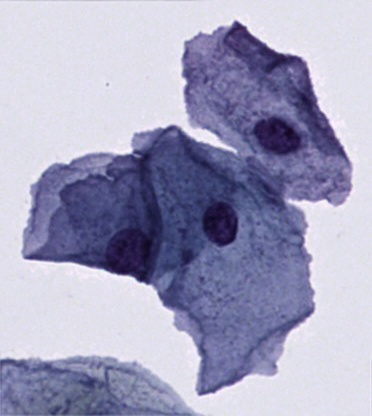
ThinPrep urine specimen, Pap stain; focal planes merged into one sharp picture.
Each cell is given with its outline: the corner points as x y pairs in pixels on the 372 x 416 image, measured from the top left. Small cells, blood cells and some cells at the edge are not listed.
- [185 43 181 67 186 84 184 104 190 124 194 128 214 133 224 144 238 150 253 180 271 196 282 200 287 198 302 202 342 204 352 189 352 163 328 119 318 108 310 70 300 56 270 50 238 22 222 26 213 34 199 34]: superficial squamous epithelial cell
- [49 167 30 190 32 210 22 238 24 258 44 262 75 262 105 268 123 276 132 276 141 282 152 282 162 252 162 214 152 180 141 157 96 152 81 156 71 164 54 164]: superficial squamous epithelial cell
- [143 130 135 133 132 138 132 150 138 158 138 184 141 193 136 209 136 221 148 243 152 283 159 300 174 313 175 326 190 336 200 356 196 394 206 396 233 385 248 374 273 376 278 372 278 360 288 332 303 323 314 312 316 306 314 291 310 286 312 256 304 246 308 230 304 212 288 204 277 180 249 158 202 144 176 126]: superficial squamous epithelial cell
Cells identified: 3 superficial squamous cells.